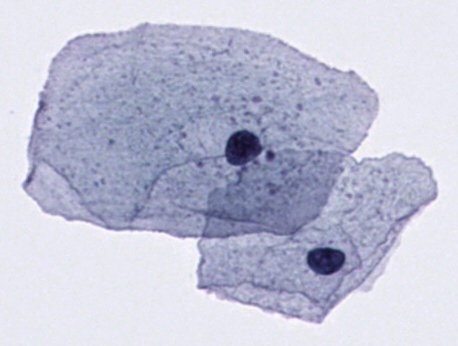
ThinPrep urine specimen, Pap stain; focal planes merged into one sharp picture.
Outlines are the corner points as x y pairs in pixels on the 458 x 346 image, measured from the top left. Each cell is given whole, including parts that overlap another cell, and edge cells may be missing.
1. Superficial squamous epithelial cell: [52 59 33 123 29 143 31 169 25 189 43 210 71 221 88 221 115 231 159 231 176 237 230 237 253 231 291 234 315 219 322 211 331 191 349 169 352 153 366 139 379 111 379 97 355 72 333 69 273 36 235 27 143 23 118 33 79 35 68 42]
2. Superficial squamous epithelial cell: [422 160 392 153 377 159 353 161 334 151 309 153 288 149 271 151 241 166 209 199 201 237 197 242 197 286 201 291 223 301 253 305 290 319 321 323 336 304 349 294 373 289 377 279 384 273 391 254 399 246 403 229 418 212 435 201 439 189 432 171]
2 superficial squamous cells.